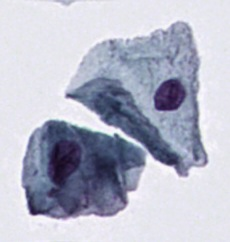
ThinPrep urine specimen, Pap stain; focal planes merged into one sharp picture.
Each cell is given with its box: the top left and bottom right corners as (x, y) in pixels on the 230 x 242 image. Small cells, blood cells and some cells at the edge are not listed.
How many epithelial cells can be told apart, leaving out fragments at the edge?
2 superficial squamous cells.
Superficial squamous cells: (65, 21), (207, 175); (21, 119), (147, 219)